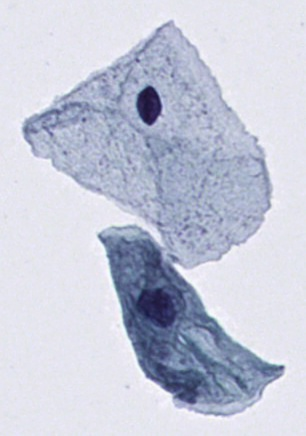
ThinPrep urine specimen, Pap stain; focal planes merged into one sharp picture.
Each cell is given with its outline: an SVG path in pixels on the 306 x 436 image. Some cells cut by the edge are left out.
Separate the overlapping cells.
In this view: 2 superficial squamous cells.
- d="M166 22L125 56L117 58L111 66L92 74L69 94L59 96L39 114L29 116L23 123L21 132L31 152L37 157L49 160L56 169L85 189L101 194L143 221L158 235L172 261L179 266L193 268L203 262H213L222 258L230 247L243 243L257 232L271 206L273 186L263 146L223 102L219 84L193 45L175 23Z": superficial squamous cell
- d="M103 230L99 234V240L107 251L111 278L123 310L125 330L139 366L153 382L173 396L177 408L209 416H232L254 405L266 386L285 374V368L281 364L266 362L225 334L221 325L203 306L197 290L175 268L147 230L134 224Z": superficial squamous cell